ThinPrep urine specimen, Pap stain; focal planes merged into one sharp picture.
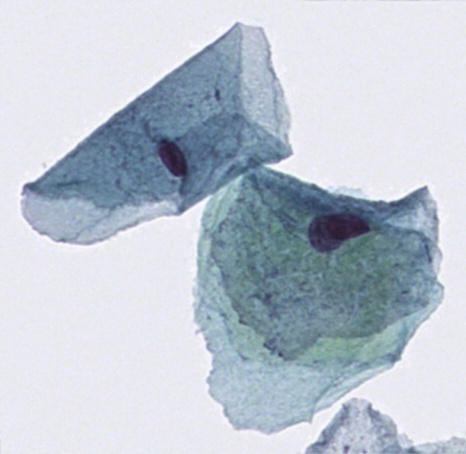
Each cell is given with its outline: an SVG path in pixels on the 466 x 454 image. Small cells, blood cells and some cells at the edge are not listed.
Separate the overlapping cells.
Cells identified: 2 superficial squamous cells.
1. Superficial squamous cell: d="M264 31L251 25H234L213 45L162 78L123 111L95 129L41 179L25 185L21 189V211L33 229L60 243L94 245L123 229L145 221L180 215L245 171L287 158L291 153L287 141L291 116L273 70L271 48Z"
2. Superficial squamous cell: d="M427 189L399 201H361L346 195H332L317 185L271 168L249 167L212 196L203 210L197 243L193 317L213 357L207 380L209 395L220 404L234 428L241 431L277 433L289 425L309 422L320 411L329 409L339 398L396 364L414 332L439 306L445 295L442 284L437 280L443 258L437 244V215L435 204Z"